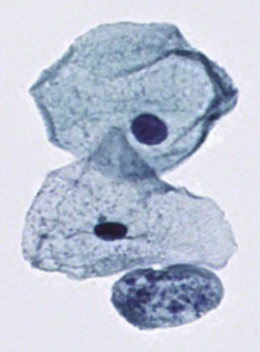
Urine cytology, liquid-based preparation, Papanicolaou stain.
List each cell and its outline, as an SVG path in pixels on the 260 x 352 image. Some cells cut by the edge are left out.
Superficial squamous epithelial cell at d="M102 24L82 34L54 66L39 76L30 93L36 100L46 126L48 140L52 144L86 161L112 180L150 184L160 174L171 171L189 159L202 146L212 127L238 102V90L226 72L202 52L194 50L173 24Z"
Superficial squamous epithelial cell at d="M22 232V254L31 265L39 270L62 272L74 280L105 278L129 268L154 264L174 270L201 268L215 272L226 265L236 250V239L219 207L205 196H198L185 188L157 179L140 150L123 132L106 135L89 155L48 174L26 215Z"
Superficial squamous epithelial cell at d="M224 286L210 270L192 264H174L166 268H144L128 272L116 280L111 300L118 312L136 328L157 330L184 326L212 311L223 298Z"
3 superficial squamous cells.